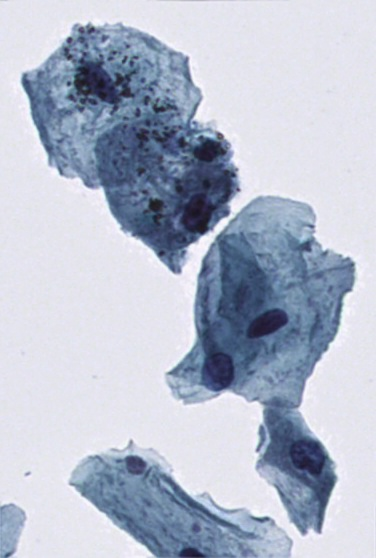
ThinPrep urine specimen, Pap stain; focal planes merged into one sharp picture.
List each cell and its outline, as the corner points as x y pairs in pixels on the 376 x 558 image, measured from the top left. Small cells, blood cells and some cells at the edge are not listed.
1. Superficial squamous cell: [76 25 71 36 44 64 22 75 22 87 30 97 30 114 40 133 48 161 60 174 69 179 80 179 90 187 102 187 107 191 129 191 163 158 187 152 190 123 198 109 202 93 191 81 188 57 173 51 149 34 130 29 122 23 99 27 90 23]
2. Superficial squamous cell: [119 125 106 133 98 146 98 171 108 206 126 233 145 242 162 263 178 273 182 271 186 261 187 248 227 215 230 203 240 189 240 175 232 164 232 146 212 125]
3. Superficial squamous cell: [264 195 252 199 229 222 202 259 194 300 194 322 198 332 196 346 200 354 198 376 202 384 216 395 224 391 234 391 248 401 298 409 308 377 338 333 342 301 356 281 356 267 352 259 329 251 317 242 314 237 316 217 306 203]
4. Superficial squamous cell: [243 230 214 237 217 248 217 291 211 315 198 338 167 373 173 395 179 403 190 404 206 400 243 384 293 340 301 325 299 316 272 289 265 276 263 263]
5. Superficial squamous cell: [271 401 264 407 264 419 256 449 256 468 278 491 292 523 303 533 318 533 324 521 330 493 338 480 336 464 325 446 311 434 296 407 283 401]
Cells identified: 5 superficial squamous cells.